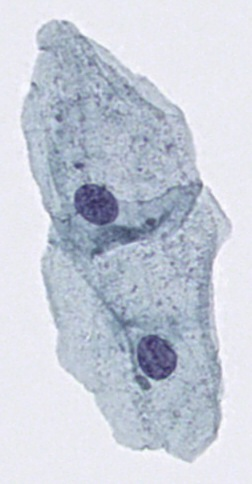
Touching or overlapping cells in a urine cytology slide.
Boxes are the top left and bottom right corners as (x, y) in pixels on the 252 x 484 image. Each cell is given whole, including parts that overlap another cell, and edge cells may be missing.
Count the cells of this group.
2 superficial squamous cells.
Superficial squamous cell at (20, 20), (203, 264)
Superficial squamous cell at (40, 184), (232, 462)